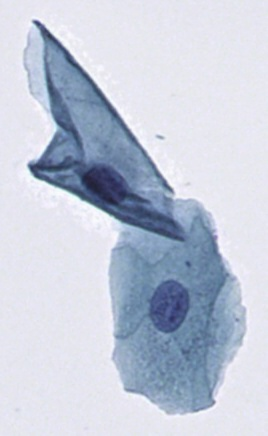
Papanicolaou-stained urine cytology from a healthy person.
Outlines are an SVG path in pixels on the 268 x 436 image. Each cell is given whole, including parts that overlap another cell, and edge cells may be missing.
Superficial squamous epithelial cell at d="M35 20L30 28L24 52V68L28 74V86L32 96L47 107L58 124V130L45 153L31 164L30 172L38 179L69 191L134 228L148 230L177 242L194 239L198 232L192 212L182 204L187 200L174 198L168 181L138 144L132 130L126 126L102 90L50 30Z"
Superficial squamous epithelial cell at d="M176 200L172 210L167 214L152 216L141 224L125 227L110 254L108 283L114 316L112 356L120 372L122 386L132 394L146 396L168 414H191L207 410L216 404V393L224 380L226 368L242 345L248 320L242 302L240 282L218 250L216 226L212 216L194 200Z"
2 superficial squamous cells.